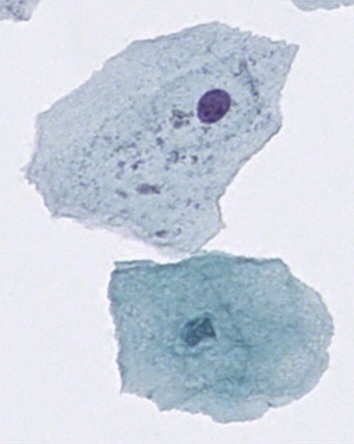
Touching or overlapping cells in a urine cytology slide.
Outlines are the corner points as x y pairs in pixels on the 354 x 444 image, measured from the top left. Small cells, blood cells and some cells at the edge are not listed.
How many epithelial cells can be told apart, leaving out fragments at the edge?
In this view: 2 superficial squamous cells.
Superficial squamous epithelial cell at [299 48 291 42 271 40 221 22 185 28 169 36 137 40 108 60 83 86 38 115 35 122 35 148 25 168 25 175 39 190 53 216 72 218 93 230 109 230 129 240 139 240 168 258 184 258 201 250 223 228 219 208 221 195 243 164 280 130 283 118 279 98]
Superficial squamous epithelial cell at [117 263 108 284 107 298 119 346 117 366 121 372 121 388 127 394 143 396 160 410 183 410 193 414 205 414 223 424 253 420 264 415 270 408 281 408 306 395 315 388 329 366 329 347 333 338 331 314 317 292 294 277 286 264 277 258 246 258 212 250 169 264 158 264 149 260 127 260]